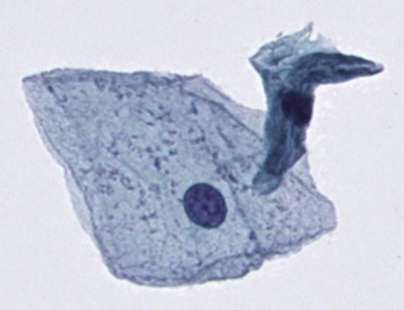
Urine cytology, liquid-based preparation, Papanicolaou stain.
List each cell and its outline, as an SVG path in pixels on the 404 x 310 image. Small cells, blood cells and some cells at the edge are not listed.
Superficial squamous epithelial cell at d="M379 63L341 54L328 40L316 37L310 25L296 33L282 35L253 55L250 63L260 73L268 99V115L264 129L268 153L256 180L257 188L264 189L279 180L306 155V133L314 108L315 89L324 83H345L378 75L382 71Z"
Superficial squamous epithelial cell at d="M22 81L42 141L51 156L64 169L66 186L77 219L96 243L108 271L119 279L142 287H190L208 281L238 279L259 268L264 261L294 255L318 238L332 233L338 225L333 205L314 184L303 135L293 133L270 113L237 104L202 75L150 71L112 73L66 67L34 73Z"
Cells identified: 2 superficial squamous cells.